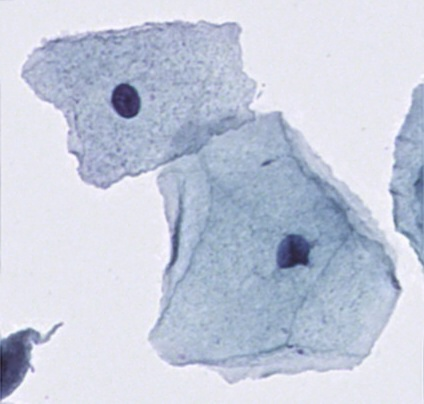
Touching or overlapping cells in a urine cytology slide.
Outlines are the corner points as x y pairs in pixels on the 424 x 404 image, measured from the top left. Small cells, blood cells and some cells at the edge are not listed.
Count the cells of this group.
2 superficial squamous cells.
Superficial squamous epithelial cell at [239 23 213 24 181 20 149 22 123 30 101 30 46 40 38 46 23 65 22 76 40 99 64 114 68 124 66 148 77 158 81 178 96 188 108 188 126 176 149 172 174 158 191 154 209 139 234 129 250 118 249 106 258 87 242 69 242 26]
Superficial squamous epithelial cell at [190 118 178 130 173 153 156 176 156 184 164 200 164 216 170 234 170 253 162 276 159 316 148 337 153 348 166 363 174 366 212 366 230 382 238 382 243 378 264 378 274 374 356 368 370 354 402 293 396 276 396 256 380 225 364 202 334 178 323 159 313 152 282 113 274 110 254 114 249 110 235 110]